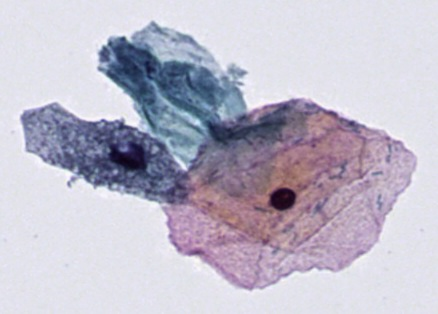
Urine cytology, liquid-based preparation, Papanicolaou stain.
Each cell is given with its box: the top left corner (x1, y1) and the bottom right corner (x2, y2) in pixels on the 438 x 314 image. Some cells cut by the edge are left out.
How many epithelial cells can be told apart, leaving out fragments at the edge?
2 superficial squamous cells.
1. Superficial squamous epithelial cell: x1=21, y1=103, x2=191, y2=203
2. Superficial squamous epithelial cell: x1=163, y1=99, x2=417, y2=289